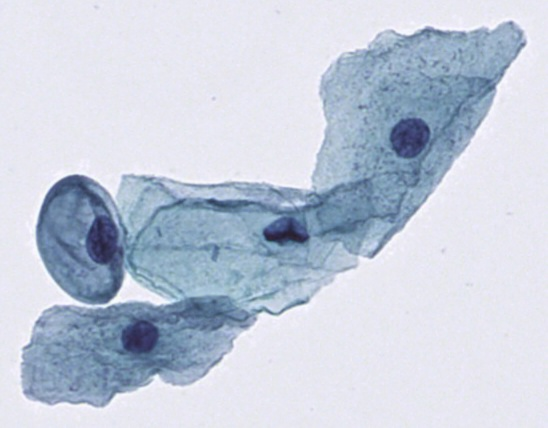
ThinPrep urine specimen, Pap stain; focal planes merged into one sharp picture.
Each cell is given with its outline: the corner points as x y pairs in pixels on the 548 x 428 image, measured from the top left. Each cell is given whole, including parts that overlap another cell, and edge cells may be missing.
- [517 24 506 22 495 29 480 28 471 32 424 28 412 36 402 36 393 30 380 32 368 48 343 54 332 64 320 82 320 98 328 126 312 174 316 196 304 212 307 227 314 235 341 242 357 256 374 256 384 248 422 206 474 136 492 104 498 80 526 43 526 36]: superficial squamous epithelial cell
- [74 174 58 181 44 197 36 224 36 246 48 274 64 292 80 302 106 304 115 297 124 282 124 247 114 200 106 188 96 180]: superficial squamous epithelial cell
- [116 195 116 217 124 240 128 273 142 288 171 300 193 321 200 324 209 324 233 316 278 316 290 308 305 305 336 274 356 268 361 257 377 253 404 222 389 205 382 190 370 180 350 180 313 194 308 190 278 188 262 182 182 184 161 176 130 174 123 177]: superficial squamous epithelial cell
- [258 314 241 308 230 298 190 298 168 306 152 306 139 301 122 302 112 306 52 306 36 320 32 336 22 351 24 396 28 400 44 404 68 402 104 408 116 394 138 390 157 376 172 386 188 386 208 373 232 350 239 333 249 328]: superficial squamous epithelial cell
4 superficial squamous cells.